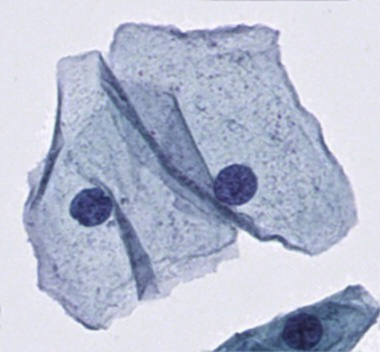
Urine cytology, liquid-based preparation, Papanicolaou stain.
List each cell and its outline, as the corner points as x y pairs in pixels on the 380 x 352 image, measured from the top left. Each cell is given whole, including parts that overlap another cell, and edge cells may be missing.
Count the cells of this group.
Cells identified: 2 superficial squamous cells.
- [116 28 106 59 100 68 100 84 128 126 147 142 155 155 158 170 168 186 186 203 212 220 240 228 260 241 277 242 290 251 312 256 328 250 351 231 358 220 350 181 324 144 318 121 298 100 280 58 280 35 275 29 263 24 226 24 212 30 180 30 168 24 128 22]: superficial squamous epithelial cell
- [88 52 67 56 57 64 58 109 54 144 49 155 29 173 30 192 24 208 24 226 38 260 40 290 57 301 68 316 87 329 106 330 120 317 128 316 141 300 166 297 183 282 212 273 224 261 236 258 238 228 234 218 212 196 209 171 176 102 163 94 156 96 156 121 153 124 148 123 129 92 112 74 102 54]: superficial squamous epithelial cell